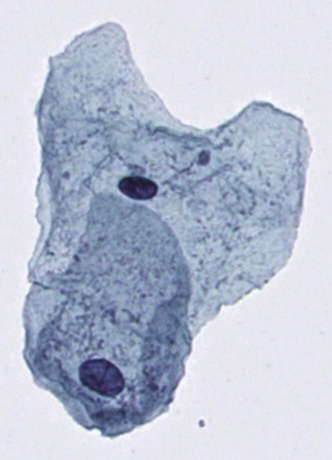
Touching or overlapping cells in a urine cytology slide.
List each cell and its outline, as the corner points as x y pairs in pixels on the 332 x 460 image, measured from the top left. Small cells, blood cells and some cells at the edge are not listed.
1. Superficial squamous epithelial cell: [108 22 83 32 70 42 64 52 50 58 44 93 36 106 38 134 42 147 42 169 36 186 36 218 42 231 36 252 28 266 28 276 31 284 65 292 84 290 94 294 118 314 142 322 146 329 146 338 152 346 180 346 190 341 222 307 236 303 245 294 264 285 288 261 298 234 306 170 312 146 300 118 260 100 250 102 236 118 210 132 185 126 168 114 159 98 146 86 132 59 121 26]
2. Superficial squamous epithelial cell: [116 192 98 198 92 208 82 244 70 266 56 275 33 283 24 300 22 312 26 329 24 359 32 370 35 382 54 394 79 425 89 430 98 430 109 438 127 434 168 410 184 376 186 360 192 349 192 332 188 323 190 272 173 229 159 213 139 200]
In this view: 2 superficial squamous cells.